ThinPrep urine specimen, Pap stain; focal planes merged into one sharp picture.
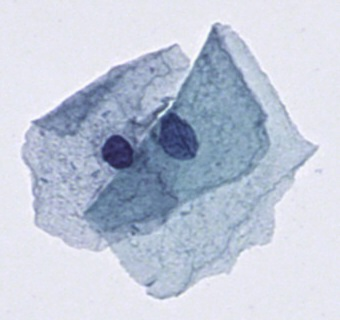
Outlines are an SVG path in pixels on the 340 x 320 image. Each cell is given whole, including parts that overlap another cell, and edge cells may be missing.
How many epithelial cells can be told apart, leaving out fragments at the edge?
2 superficial squamous cells.
- d="M180 44L114 67L32 121L30 131L25 136L22 155L32 173L35 196L33 210L36 213V226L41 231L60 237L68 247L103 251L127 237L154 234L172 221L179 200L167 195V188L163 186L160 173L149 171L151 156L144 150V143L151 126L168 108L170 101L180 97L186 87L190 64L183 55Z": superficial squamous cell
- d="M223 24H216L211 29L207 42L181 85L171 109L150 126L136 151L120 172L102 188L88 209V224L111 247L127 273L139 281L151 297L160 300L182 295L202 278L229 272L241 251L250 246L268 244L274 236V208L294 180L296 170L315 152L316 146L298 134L276 90L259 69L245 43Z": superficial squamous cell